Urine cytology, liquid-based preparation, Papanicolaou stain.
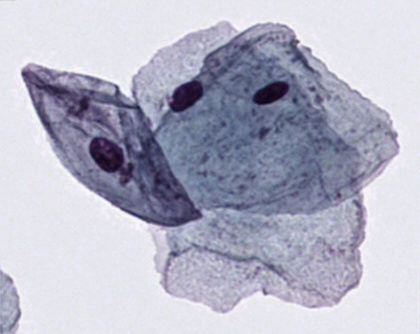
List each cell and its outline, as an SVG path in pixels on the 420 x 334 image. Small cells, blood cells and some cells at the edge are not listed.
- d="M258 23L234 35L207 54L196 81L172 97L167 113L156 125L154 141L172 177L191 202L200 209L230 207L263 213H316L328 205L351 197L368 185L396 155L398 139L387 112L378 109L340 81L313 52L298 43L290 27L280 23Z": superficial squamous cell
- d="M23 67L22 77L30 92L33 107L48 135L52 151L80 183L122 211L159 227H175L196 213L195 206L168 167L147 117L134 99L108 81L96 77L56 71L34 63Z": superficial squamous cell
- d="M156 51L133 79L136 126L140 142V152L135 164V184L147 206L149 234L155 251V273L159 275L164 290L201 305L214 314L225 313L246 296L255 293L305 307L334 306L354 290L363 272L359 248L366 236L369 216L361 192L362 170L357 152L327 125L314 108L297 76L279 66L257 44L240 34L234 22L225 20L203 31L186 35Z": superficial squamous cell
In this view: 3 superficial squamous cells.